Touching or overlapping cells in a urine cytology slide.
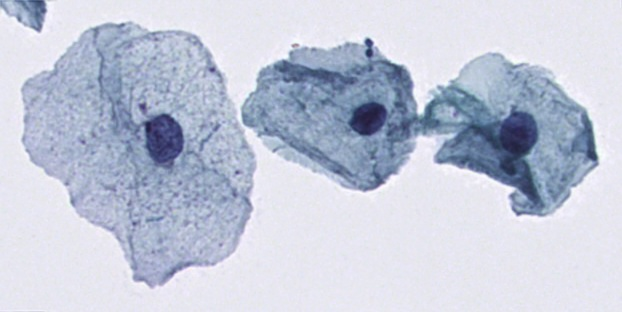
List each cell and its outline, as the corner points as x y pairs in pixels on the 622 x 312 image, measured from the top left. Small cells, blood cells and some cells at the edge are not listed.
- [295 46 287 59 269 64 259 72 257 88 243 104 241 117 244 124 257 132 261 141 277 156 325 174 340 186 361 192 370 192 381 186 409 162 421 133 421 121 409 71 400 64 387 60 369 40 348 42 327 50]: superficial squamous cell
- [483 54 468 63 456 81 445 88 443 103 458 116 461 124 451 138 437 148 433 160 437 164 485 174 515 188 509 203 511 210 520 216 548 216 567 200 569 192 599 163 591 119 585 109 563 92 547 68 532 64 511 64 501 54]: superficial squamous cell
- [103 24 86 30 51 71 41 72 23 84 23 145 35 164 65 184 73 208 85 220 107 228 119 240 133 278 141 284 159 288 187 266 216 264 233 252 241 240 241 234 252 212 251 192 257 158 238 120 237 108 229 96 225 76 200 39 186 30 147 32 133 22]: superficial squamous cell
In this view: 3 superficial squamous cells.